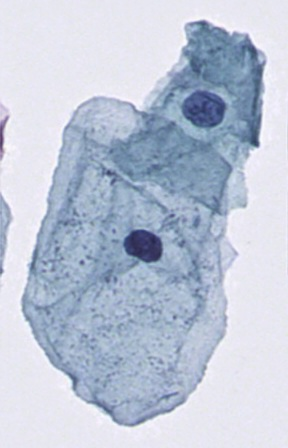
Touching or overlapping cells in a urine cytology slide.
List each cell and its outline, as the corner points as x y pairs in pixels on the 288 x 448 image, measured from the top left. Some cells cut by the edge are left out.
Superficial squamous epithelial cell at [194 20 184 29 186 44 178 61 145 99 144 112 141 113 134 132 113 146 112 160 118 170 134 182 162 186 212 210 227 213 245 208 248 204 248 188 242 164 260 139 266 57 246 33 227 32 205 20]
Superficial squamous epithelial cell at [95 96 78 106 62 134 58 166 48 194 48 207 28 270 22 311 30 322 34 338 45 351 48 360 71 378 77 397 102 409 121 426 138 426 154 416 172 411 185 402 203 379 214 350 226 334 224 274 236 258 236 251 226 238 228 213 236 205 242 181 240 174 218 152 176 124 144 113 125 100]
In this view: 2 superficial squamous cells.